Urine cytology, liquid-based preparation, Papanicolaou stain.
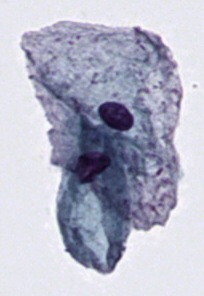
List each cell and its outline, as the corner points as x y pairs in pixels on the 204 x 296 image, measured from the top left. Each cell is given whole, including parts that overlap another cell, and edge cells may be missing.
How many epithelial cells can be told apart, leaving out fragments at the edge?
2 superficial squamous cells.
- [26 32 20 40 20 46 26 58 30 82 51 126 48 136 52 142 52 162 84 180 96 183 102 191 111 218 127 222 129 227 147 230 164 223 176 205 176 188 182 180 182 164 174 148 174 131 178 124 182 84 177 62 162 38 154 32 136 26 116 28 70 20]: superficial squamous cell
- [76 112 52 127 48 133 52 144 50 160 62 170 62 182 56 200 56 219 70 255 81 265 102 274 110 274 126 250 130 232 132 230 148 230 161 224 162 220 144 204 144 193 150 183 150 175 139 150 129 139 106 124]: superficial squamous cell